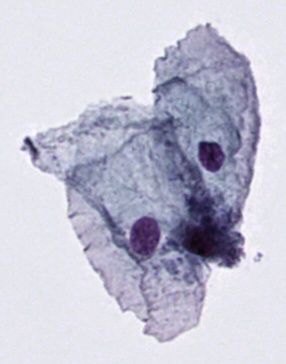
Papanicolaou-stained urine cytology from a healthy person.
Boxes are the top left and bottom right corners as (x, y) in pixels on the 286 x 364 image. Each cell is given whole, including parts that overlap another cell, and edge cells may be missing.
1. Superficial squamous cell: (149, 24), (261, 232)
2. Superficial squamous cell: (25, 96), (217, 343)
2 superficial squamous cells.